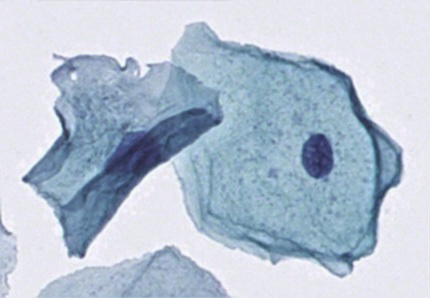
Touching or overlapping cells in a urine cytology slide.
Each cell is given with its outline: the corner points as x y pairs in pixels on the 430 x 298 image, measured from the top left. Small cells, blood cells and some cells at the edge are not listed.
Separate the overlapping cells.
2 superficial squamous cells.
1. Superficial squamous cell: [193 74 177 65 159 63 142 77 136 62 120 63 105 55 77 56 54 71 53 81 59 85 60 94 53 110 63 125 63 135 28 172 25 183 36 190 56 213 71 257 82 258 125 197 150 170 173 159 218 123 221 111 214 92]
2. Superficial squamous cell: [188 21 181 39 170 53 171 66 156 107 156 119 193 225 216 245 264 257 272 265 284 258 303 258 324 267 333 276 348 275 352 266 375 251 380 207 389 192 399 187 403 169 403 149 394 143 386 130 370 119 355 80 346 72 305 54 273 52 254 43 241 44 224 39 213 33 203 21]